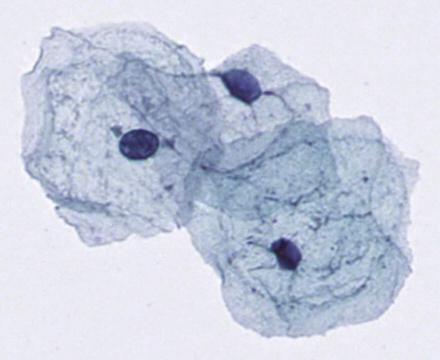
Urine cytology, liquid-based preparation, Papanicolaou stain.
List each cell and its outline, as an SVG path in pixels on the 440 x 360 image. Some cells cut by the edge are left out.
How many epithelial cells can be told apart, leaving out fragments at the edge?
Cells identified: 3 superficial squamous cells.
- d="M140 22L101 24L82 30L54 28L42 40L38 63L32 71L22 76L20 83L24 100V168L42 184L44 192L58 207L60 216L72 224L81 239L90 246L120 242L134 234L142 238H152L182 228L199 197L202 183L217 171L224 154L222 110L202 60L186 46L175 43L150 25Z": superficial squamous cell
- d="M182 89L178 97L180 125L186 142L192 149V168L182 183V190L189 200L202 199L204 188L208 183L229 180L240 184L245 191L243 200L236 208L262 214L279 208L312 204L331 188L334 182V164L326 140L330 96L326 88L308 76L286 66L264 47L253 44L234 53L220 66L207 71Z": superficial squamous cell
- d="M371 117L330 120L324 124L294 122L264 136L238 140L230 146L208 150L196 162L186 182L190 204L185 212L184 224L197 250L222 279V296L235 321L242 327L269 338H303L321 335L341 326L375 320L386 312L410 276L412 252L407 244L406 232L410 223V192L420 177V166L415 160L402 155L395 145L386 140Z": superficial squamous cell